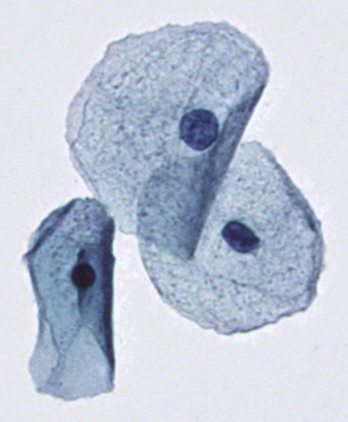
Papanicolaou-stained urine cytology from a healthy person.
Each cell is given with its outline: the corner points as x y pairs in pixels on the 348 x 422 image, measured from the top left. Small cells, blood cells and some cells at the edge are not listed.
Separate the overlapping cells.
3 superficial squamous cells.
1. Superficial squamous cell: [225 22 164 25 156 31 131 33 112 42 73 97 66 113 64 137 70 150 70 161 93 196 114 217 120 231 134 233 145 245 171 255 189 254 199 241 220 193 226 169 270 78 270 66 262 49 250 37]
2. Superficial squamous cell: [256 141 244 141 234 149 219 147 197 159 168 164 148 181 138 205 136 235 140 243 140 256 155 289 174 311 221 335 248 333 306 311 316 298 318 279 326 262 326 245 320 221 288 173 271 152]
3. Superficial squamous cell: [91 197 72 199 51 212 31 235 28 251 22 259 30 272 40 312 38 341 28 365 30 375 39 393 69 401 112 391 116 371 112 249 116 225 108 209 98 199]